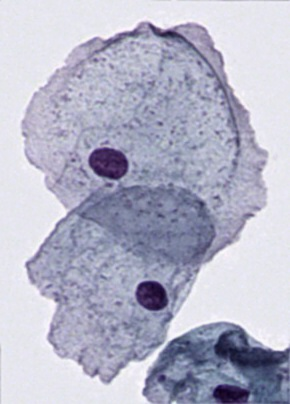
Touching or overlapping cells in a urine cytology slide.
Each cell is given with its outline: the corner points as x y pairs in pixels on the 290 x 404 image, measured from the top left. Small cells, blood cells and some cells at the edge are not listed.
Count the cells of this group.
2 superficial squamous cells.
Superficial squamous cell at [88 40 70 52 63 66 31 98 21 122 25 155 34 167 45 174 47 188 73 216 97 224 129 253 151 264 178 264 199 268 203 262 237 241 246 221 267 206 269 198 263 180 269 154 256 140 249 113 227 80 221 53 213 45 209 32 196 22 159 28 144 21 137 28 120 32 113 37]
Superficial squamous cell at [176 186 144 184 107 188 82 201 57 222 40 249 25 265 29 282 42 296 57 304 47 333 47 340 57 355 79 362 85 373 109 384 129 363 149 358 162 345 169 334 175 314 185 304 195 284 201 264 217 252 217 230 211 212 202 199]